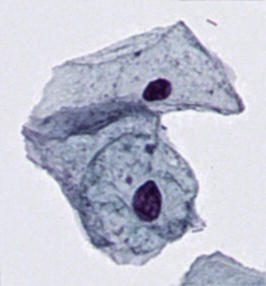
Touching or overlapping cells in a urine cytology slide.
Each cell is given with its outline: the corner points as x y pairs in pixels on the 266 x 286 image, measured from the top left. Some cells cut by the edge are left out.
1. Superficial squamous epithelial cell: [245 104 235 90 235 74 230 66 203 45 187 23 177 21 169 27 158 27 119 40 92 55 58 65 45 86 41 101 24 125 23 134 29 141 62 141 71 137 97 135 127 117 155 117 185 109 219 115 241 115]
2. Superficial squamous epithelial cell: [28 121 23 127 27 156 61 186 77 213 77 219 87 239 113 262 119 265 147 265 168 244 179 241 185 233 199 233 204 230 205 221 199 217 195 207 199 195 198 179 168 139 156 114 136 103 113 101 82 109 62 109 49 117]
2 superficial squamous cells.